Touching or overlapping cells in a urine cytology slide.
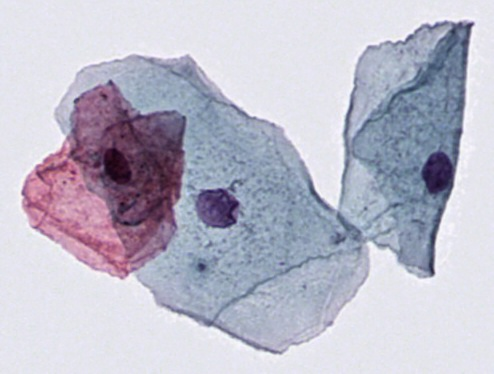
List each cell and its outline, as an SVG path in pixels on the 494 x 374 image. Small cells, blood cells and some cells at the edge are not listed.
Superficial squamous cell at d="M471 21L422 25L404 41L385 46L364 47L359 53L358 67L355 70L351 105L344 131L341 215L362 232L365 243L394 254L410 276L418 281L433 278L432 255L435 236L445 214L464 144L467 116V52Z"
Superficial squamous cell at d="M104 87L85 98L74 125L65 137L63 147L30 170L23 181L21 206L35 231L58 242L83 264L115 277H127L162 253L175 234V207L183 195V179L187 167V154L183 143L184 127L180 117L175 113L140 111L111 87Z"
Superficial squamous cell at d="M84 70L79 91L75 95L73 116L63 151L79 169L86 186L105 203L135 279L149 289L158 305L167 311L185 315L199 325L218 327L257 350L283 353L291 345L305 342L327 328L340 306L366 277L368 262L365 237L315 191L301 155L282 128L271 121L248 115L229 101L187 55L175 59L133 55L119 61L92 65Z"
In this view: 3 superficial squamous cells.